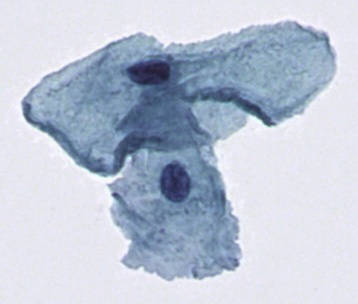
Urine cytology, liquid-based preparation, Papanicolaou stain.
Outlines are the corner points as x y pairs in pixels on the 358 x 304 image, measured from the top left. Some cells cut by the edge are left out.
1. Superficial squamous epithelial cell: [337 55 327 34 317 28 303 26 295 20 251 26 211 40 161 46 150 35 139 32 108 44 63 70 48 74 27 94 21 103 21 110 27 122 55 139 79 166 110 178 122 169 130 155 137 150 179 150 189 146 210 146 239 130 249 116 255 116 265 124 275 126 301 113 333 80 337 70]
2. Superficial squamous epithelial cell: [165 88 152 93 131 114 119 146 122 170 109 184 113 196 111 216 131 244 123 256 127 268 145 270 165 280 204 280 239 266 243 255 237 241 239 221 227 198 225 180 217 164 213 141 200 124 193 103 182 90]
Cells identified: 2 superficial squamous cells.